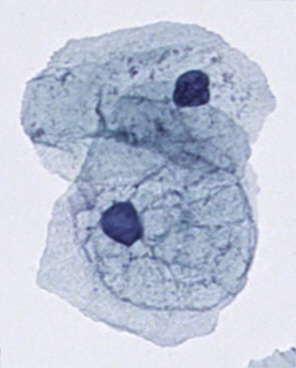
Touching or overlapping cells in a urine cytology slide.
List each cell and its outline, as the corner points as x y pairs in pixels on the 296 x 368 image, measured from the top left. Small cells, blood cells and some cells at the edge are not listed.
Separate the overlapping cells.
Cells identified: 2 superficial squamous cells.
Superficial squamous epithelial cell at [276 98 259 66 238 49 228 46 218 35 195 24 159 22 133 30 102 34 96 38 75 38 60 48 48 66 29 82 24 91 20 118 22 127 36 146 45 167 74 184 101 174 100 148 103 144 118 144 137 154 158 157 201 176 216 178 228 176 247 163 251 142 258 136 265 119 274 112]
Superficial squamous epithelial cell at [130 100 128 109 134 116 134 122 122 130 98 136 91 143 76 180 68 192 54 202 46 250 38 267 36 281 40 287 60 295 92 320 108 324 120 332 142 336 160 346 178 346 190 338 204 336 213 331 222 308 238 296 248 281 258 243 258 221 254 202 260 187 246 164 250 146 239 128 224 113 203 104 184 106]